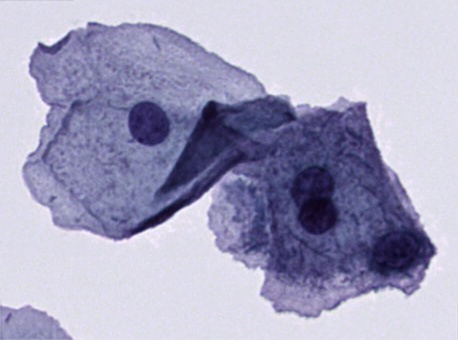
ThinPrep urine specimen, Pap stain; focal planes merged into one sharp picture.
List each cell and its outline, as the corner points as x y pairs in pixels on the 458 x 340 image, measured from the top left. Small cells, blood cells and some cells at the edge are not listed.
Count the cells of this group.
In this view: 2 superficial squamous cells.
- [23 180 32 197 50 208 53 221 59 228 89 230 110 240 126 240 158 226 186 204 193 202 203 192 199 183 204 176 219 176 241 156 245 146 253 138 289 124 294 118 293 106 285 96 266 95 256 77 232 66 171 28 155 24 87 24 53 44 37 46 31 55 29 70 35 78 39 95 51 108 41 131 41 143 24 164]: superficial squamous cell
- [340 98 322 110 294 109 294 118 289 124 253 138 218 183 208 216 211 229 217 237 217 247 242 267 264 273 264 286 260 298 272 305 276 315 291 315 300 319 319 318 353 295 363 295 378 289 400 289 410 297 418 293 427 280 435 250 428 239 419 208 404 179 381 159 378 138 368 105]: superficial squamous cell